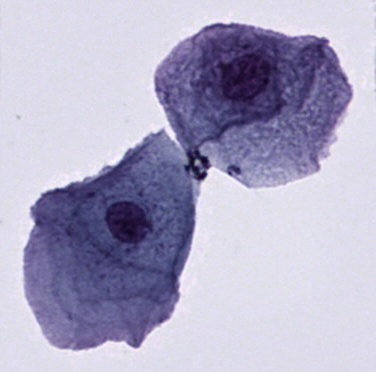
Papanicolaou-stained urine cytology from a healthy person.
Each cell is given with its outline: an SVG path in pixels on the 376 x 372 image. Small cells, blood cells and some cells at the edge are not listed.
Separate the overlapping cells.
2 superficial squamous cells.
1. Superficial squamous epithelial cell: d="M160 62L154 76V88L179 142L191 157L210 166L214 164L250 188H273L315 174L336 141L338 127L346 116V109L352 98V86L336 52L327 39L319 36H285L280 32L261 30L248 24H212L182 40Z"
2. Superficial squamous epithelial cell: d="M164 132H152L139 145L130 149L118 163L104 167L94 178L49 190L40 196L30 209L34 227L24 250V294L46 340L61 350H89L105 342H126L136 348L154 328L168 320L175 310L180 294L179 279L188 260L194 236L200 183L209 173L210 164L199 156L186 154Z"